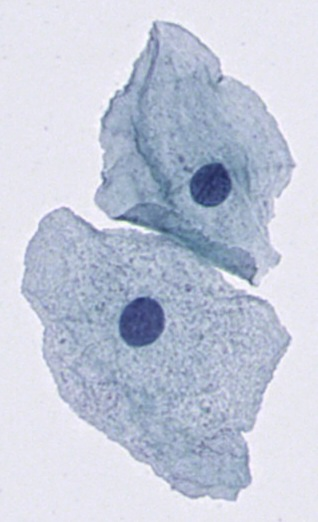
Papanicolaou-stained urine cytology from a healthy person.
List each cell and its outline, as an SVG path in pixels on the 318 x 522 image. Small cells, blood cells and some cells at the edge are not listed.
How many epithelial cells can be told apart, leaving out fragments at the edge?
2 superficial squamous cells.
- d="M156 21L153 23L143 53L137 57L129 82L114 95L101 121V185L93 201L113 221L163 234L186 247L204 263L257 285L263 275L281 259L267 238V226L273 218L275 199L288 186L295 163L275 119L269 115L258 94L237 80L224 76L217 57L193 34L175 23Z": superficial squamous epithelial cell
- d="M42 218L27 245L21 292L43 321V357L55 377L58 394L76 414L105 433L109 439L124 446L137 461L149 465L163 481L187 497H213L235 501L251 482L249 452L243 434L255 427L263 393L277 363L291 343L290 334L274 309L261 297L233 289L215 268V248L196 231L174 229L159 233H142L127 227L97 229L66 207H59Z": superficial squamous epithelial cell